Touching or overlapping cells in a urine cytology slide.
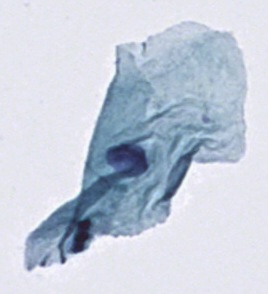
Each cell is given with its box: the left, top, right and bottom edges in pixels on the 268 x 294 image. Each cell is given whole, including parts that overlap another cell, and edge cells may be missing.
- left=78, top=21, right=248, bottom=237: superficial squamous epithelial cell
- left=23, top=167, right=146, bottom=268: superficial squamous epithelial cell
Cells identified: 2 superficial squamous cells.